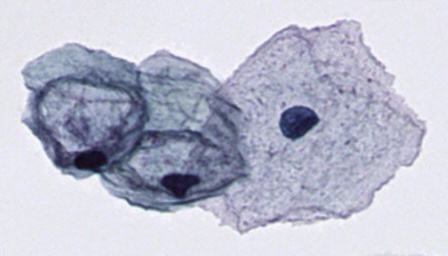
Papanicolaou-stained urine cytology from a healthy person.
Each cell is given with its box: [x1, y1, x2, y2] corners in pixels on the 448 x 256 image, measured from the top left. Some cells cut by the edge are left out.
Superficial squamous cells: [22, 44, 150, 180]; [196, 20, 426, 234]; [100, 50, 248, 212]
Cells identified: 3 superficial squamous cells.